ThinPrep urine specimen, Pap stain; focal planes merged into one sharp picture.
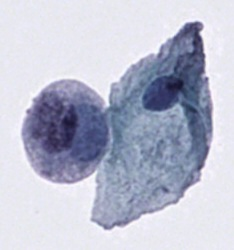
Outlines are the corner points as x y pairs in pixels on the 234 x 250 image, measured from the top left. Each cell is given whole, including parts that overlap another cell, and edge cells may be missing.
- [74 79 55 81 40 90 23 119 21 131 25 155 33 170 48 181 65 185 93 175 111 143 111 125 104 99 97 91]: superficial squamous epithelial cell
- [201 21 186 23 157 53 146 56 128 68 109 91 107 119 111 129 111 144 97 171 97 188 91 210 94 223 103 229 116 229 145 213 173 205 190 186 201 179 213 137 213 99 205 73]: superficial squamous epithelial cell
2 superficial squamous cells.